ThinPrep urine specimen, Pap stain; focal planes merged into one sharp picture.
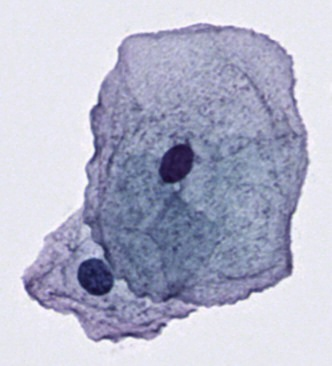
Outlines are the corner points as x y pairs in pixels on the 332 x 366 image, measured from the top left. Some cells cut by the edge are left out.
Superficial squamous epithelial cell at [135 33 121 41 118 62 104 77 98 101 88 116 94 135 94 156 86 167 90 180 82 213 94 238 102 247 108 267 136 293 150 299 178 297 198 307 234 305 252 293 265 291 292 273 294 266 290 227 308 168 308 136 294 100 296 81 292 58 274 39 246 27 220 27 198 23 182 29]
Superficial squamous epithelial cell at [166 181 136 179 124 184 89 187 84 207 47 235 39 255 24 271 22 281 29 296 40 307 61 315 76 317 86 337 92 341 117 343 130 337 154 339 170 321 190 316 197 307 194 289 212 253 216 230 211 220 192 209]
2 superficial squamous cells.